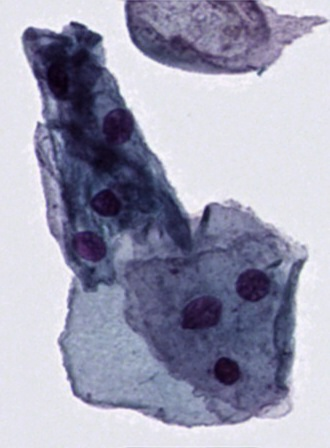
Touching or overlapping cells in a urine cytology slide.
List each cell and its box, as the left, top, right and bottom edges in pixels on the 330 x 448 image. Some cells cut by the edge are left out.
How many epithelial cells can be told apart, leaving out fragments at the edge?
2 superficial squamous cells.
1. Superficial squamous epithelial cell: left=58, top=200, right=309, bottom=426
2. Superficial squamous epithelial cell: left=120, top=229, right=310, bottom=423